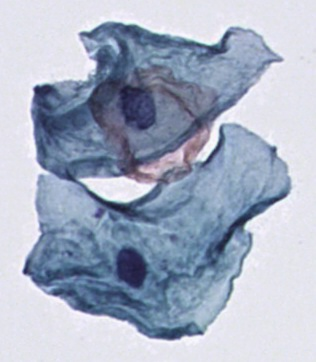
ThinPrep urine specimen, Pap stain; focal planes merged into one sharp picture.
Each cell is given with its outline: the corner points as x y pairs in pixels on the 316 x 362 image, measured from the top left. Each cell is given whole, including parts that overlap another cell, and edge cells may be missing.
- [36 161 41 168 62 179 91 179 117 175 135 177 142 169 153 168 163 158 178 152 185 153 187 159 194 163 208 140 210 123 220 113 234 107 264 71 280 57 268 48 257 32 241 27 230 27 217 45 203 45 182 37 156 35 142 27 112 21 103 23 92 31 82 31 80 40 94 62 91 76 84 81 46 83 32 89 30 114 34 127]: superficial squamous cell
- [287 165 270 143 242 125 224 123 220 128 220 139 208 158 196 165 168 173 150 193 130 203 106 201 74 175 43 173 36 184 34 198 41 234 24 263 24 273 46 295 66 301 72 309 126 321 142 335 152 339 179 341 184 337 203 335 229 301 234 281 252 249 248 221 272 204 282 201 290 193 292 184]: superficial squamous cell
In this view: 2 superficial squamous cells.